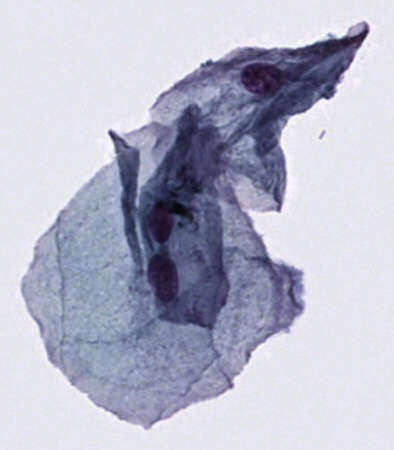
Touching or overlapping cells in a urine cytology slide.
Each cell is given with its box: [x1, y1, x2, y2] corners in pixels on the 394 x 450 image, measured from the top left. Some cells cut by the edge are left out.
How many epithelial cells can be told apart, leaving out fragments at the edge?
3 superficial squamous cells.
1. Superficial squamous epithelial cell: [141, 23, 369, 262]
2. Superficial squamous epithelial cell: [136, 150, 228, 330]
3. Superficial squamous epithelial cell: [21, 123, 305, 427]